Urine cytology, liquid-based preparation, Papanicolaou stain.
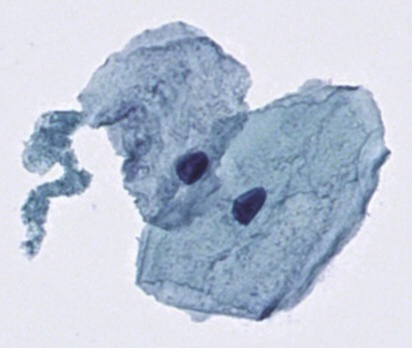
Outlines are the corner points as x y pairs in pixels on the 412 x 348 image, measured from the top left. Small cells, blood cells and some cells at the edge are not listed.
- [184 22 172 22 160 28 146 30 130 40 124 49 109 57 96 70 78 97 84 123 92 128 106 130 113 148 123 157 122 182 134 198 144 220 173 230 190 224 221 193 222 185 216 170 219 161 248 118 250 110 246 105 246 94 252 83 249 71 239 61 225 53 204 32]: superficial squamous epithelial cell
- [367 89 360 86 333 86 320 80 309 80 294 94 276 99 260 110 240 108 218 120 203 147 185 158 182 164 184 184 181 190 146 220 146 226 138 237 138 287 162 304 182 309 195 322 202 322 211 316 264 320 274 313 286 312 303 301 318 284 328 264 359 231 366 218 368 203 378 187 380 170 390 156 390 150 384 142 384 125 380 110]: superficial squamous epithelial cell
Cells identified: 2 superficial squamous cells.